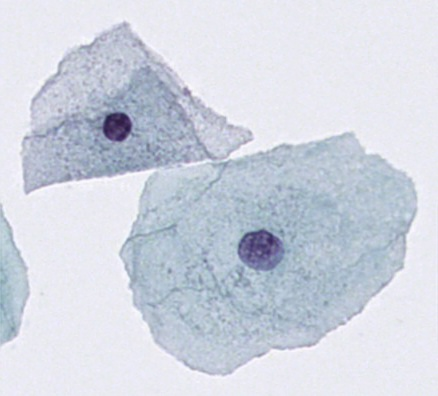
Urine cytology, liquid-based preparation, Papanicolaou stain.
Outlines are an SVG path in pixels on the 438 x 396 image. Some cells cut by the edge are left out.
1. Superficial squamous cell: d="M252 132L229 123L207 108L188 91L165 60L145 46L133 32L131 25L121 22L100 33L93 42L69 50L61 60L57 72L45 80L31 102V128L23 138L21 146L23 190L34 192L43 186L72 180L111 178L137 170L225 160L237 148L251 142Z"
2. Superficial squamous cell: d="M415 184L409 176L396 170L381 157L365 154L355 134L348 132L296 146L281 144L266 152L227 162H209L187 168L157 170L145 182L131 235L121 248V260L127 269L134 304L159 346L189 369L212 376H227L271 350L313 346L327 332L341 327L357 316L365 304L403 268L405 236L417 213Z"
In this view: 2 superficial squamous cells.